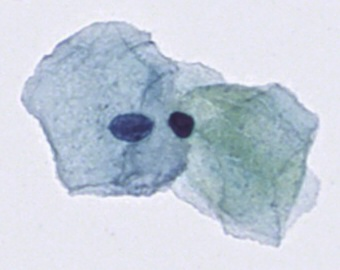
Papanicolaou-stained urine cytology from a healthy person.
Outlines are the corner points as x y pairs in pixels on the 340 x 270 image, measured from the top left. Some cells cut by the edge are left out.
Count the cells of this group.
2 superficial squamous cells.
Superficial squamous epithelial cell at [94 23 63 40 44 57 26 82 22 91 22 102 44 129 52 147 56 174 70 195 147 197 166 191 172 187 186 167 188 137 195 127 192 116 180 107 180 65 166 59 158 51 151 35 120 21]
Superficial squamous epithelial cell at [178 63 173 73 159 82 151 94 160 127 174 142 174 195 194 205 203 214 218 220 228 235 278 247 286 229 299 216 314 207 320 193 319 178 306 167 306 157 318 131 318 118 302 106 287 88 276 83 248 87 218 81 190 87 186 80 190 75 191 65]